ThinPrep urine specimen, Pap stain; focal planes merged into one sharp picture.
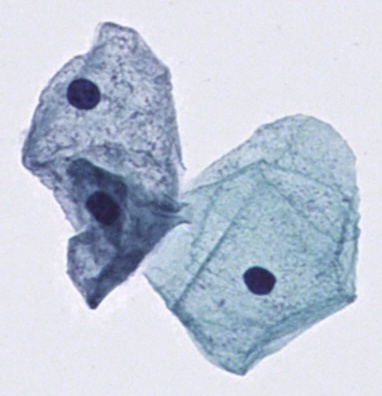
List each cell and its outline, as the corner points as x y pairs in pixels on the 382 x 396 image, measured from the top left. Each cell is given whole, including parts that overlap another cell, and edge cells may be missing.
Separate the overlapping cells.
In this view: 3 superficial squamous cells.
- [103 22 97 26 92 49 66 63 53 76 39 97 33 122 25 138 21 162 54 192 75 227 80 228 87 222 108 223 118 216 129 222 142 212 173 220 177 214 177 195 181 182 181 144 177 132 171 74 135 30 114 22]: superficial squamous epithelial cell
- [116 146 104 146 95 154 69 156 45 167 42 172 44 181 77 230 67 245 67 272 90 308 97 308 115 286 137 272 143 258 179 219 176 191 160 189 149 184 130 166 122 150]: superficial squamous epithelial cell
- [304 114 285 116 259 126 249 140 190 181 178 197 157 200 137 213 131 227 132 236 143 251 141 271 155 292 181 320 205 358 217 367 238 376 247 374 261 358 281 349 309 326 343 310 357 298 355 269 359 240 359 188 355 179 355 156 352 149 329 124]: superficial squamous epithelial cell